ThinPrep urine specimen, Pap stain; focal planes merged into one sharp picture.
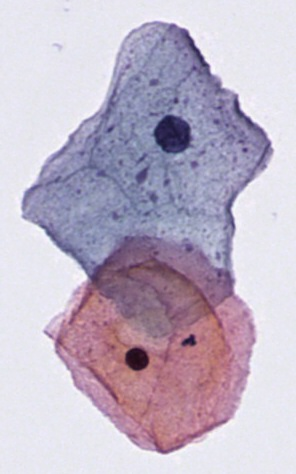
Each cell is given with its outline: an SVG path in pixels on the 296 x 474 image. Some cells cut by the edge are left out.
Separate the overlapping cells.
2 superficial squamous cells.
- d="M152 21L130 32L122 42L105 102L98 112L78 126L64 147L46 159L35 183L23 195L22 217L44 229L56 247L78 261L92 283L115 301L126 319L153 337H165L190 327L234 292V270L230 254L236 224L232 215V204L241 190L266 169L274 156V150L266 133L242 113L236 93L223 88L220 79L211 72L189 32L179 25Z": superficial squamous cell
- d="M130 237L90 274L87 281L80 283L73 291L60 317L58 331L54 336V349L60 361L68 367L78 389L96 409L108 417L115 428L136 446L169 455L191 443L199 442L212 429L226 424L235 415L250 377V361L256 343V325L246 301L212 275L199 252L180 243H164L152 237Z": superficial squamous cell